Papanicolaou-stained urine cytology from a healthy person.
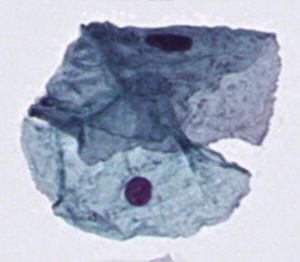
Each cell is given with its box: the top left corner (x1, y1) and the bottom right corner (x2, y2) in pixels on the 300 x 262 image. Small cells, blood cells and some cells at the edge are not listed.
1. Superficial squamous epithelial cell: x1=31, y1=21, x2=282, y2=163
2. Superficial squamous epithelial cell: x1=20, y1=75, x2=251, y2=241
2 superficial squamous cells.